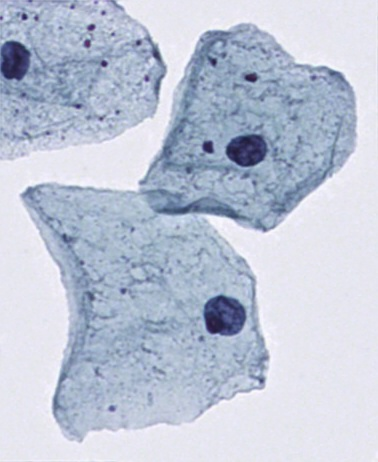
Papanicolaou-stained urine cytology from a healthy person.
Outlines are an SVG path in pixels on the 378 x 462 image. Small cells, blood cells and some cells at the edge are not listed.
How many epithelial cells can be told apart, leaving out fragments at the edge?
In this view: 2 superficial squamous cells.
1. Superficial squamous epithelial cell: d="M240 23L225 31L209 30L199 37L185 75L174 91L171 121L163 147L151 161L141 184V192L151 207L161 215H219L246 229L269 231L278 226L300 200L337 173L351 157L357 146V102L354 92L340 72L327 67L298 65L270 35L251 23Z"
2. Superficial squamous epithelial cell: d="M21 193L25 209L60 267L61 279L67 293L69 331L53 399V415L63 435L69 440L78 443L88 432L96 429H140L160 423L182 425L195 420L216 403L231 399L239 393L258 391L267 385L269 351L259 318L257 279L244 258L215 231L205 215L217 212L213 201L190 203L170 189L162 187L136 193L120 189L40 183Z"